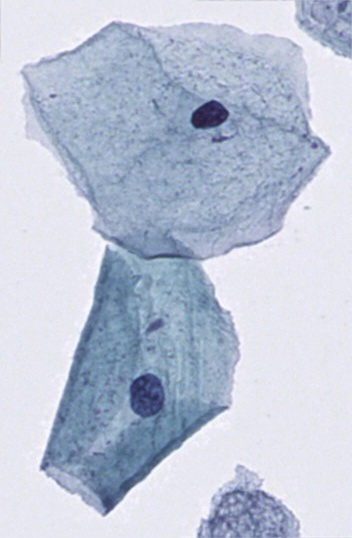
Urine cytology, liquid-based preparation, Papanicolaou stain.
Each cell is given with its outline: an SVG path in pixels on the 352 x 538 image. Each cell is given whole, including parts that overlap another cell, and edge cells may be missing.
1. Superficial squamous epithelial cell: d="M23 68L22 77L26 92L22 103L26 113L27 137L44 145L62 164L76 190L94 211L92 225L95 231L111 245L142 259L203 261L275 235L281 229L284 217L295 199L330 154V147L310 129L306 65L301 48L289 39L273 35H246L232 25L188 23L174 27H139L132 23L115 21L80 47L44 57Z"
2. Superficial squamous epithelial cell: d="M169 237H143L130 243H112L104 252L100 275L94 287V303L74 353L68 383L56 411L52 433L40 464L43 474L52 478L61 488L81 497L100 515L110 513L125 494L164 457L178 449L191 434L232 404L234 369L240 357L234 321L216 301L214 286L194 257L186 255Z"
In this view: 2 superficial squamous cells.